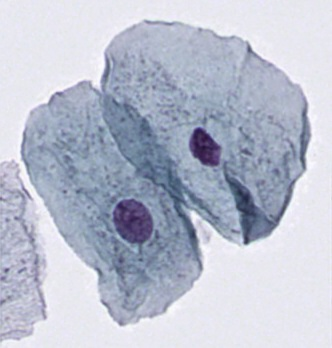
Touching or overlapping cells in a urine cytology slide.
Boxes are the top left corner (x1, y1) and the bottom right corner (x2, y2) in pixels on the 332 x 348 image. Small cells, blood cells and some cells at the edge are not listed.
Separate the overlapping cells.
Cells identified: 2 superficial squamous cells.
Superficial squamous cells: x1=100, y1=20, x2=312, y2=244; x1=22, y1=81, x2=204, y2=326